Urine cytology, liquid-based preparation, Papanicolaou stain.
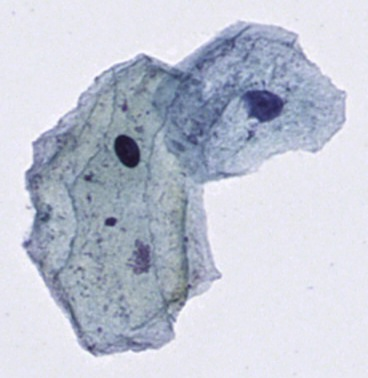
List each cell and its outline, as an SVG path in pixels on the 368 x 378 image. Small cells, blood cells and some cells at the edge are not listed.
- d="M289 30L238 21L188 55L171 70L160 87L157 98L158 109L164 121V143L182 171L199 183L241 177L254 172L274 155L289 151L314 153L325 146L346 121L345 93L326 79L318 67L306 58L298 37Z": superficial squamous cell
- d="M144 53L98 75L89 90L80 97L77 108L65 114L52 129L34 141V159L24 177L28 195L36 211L33 226L24 240V250L37 267L54 301L70 319L77 341L88 352L99 357L124 351H149L168 345L174 337L176 317L188 299L206 293L220 276V271L212 260L208 243V222L202 184L208 182L212 175L208 140L220 108L208 97L201 82Z": superficial squamous cell
2 superficial squamous cells.